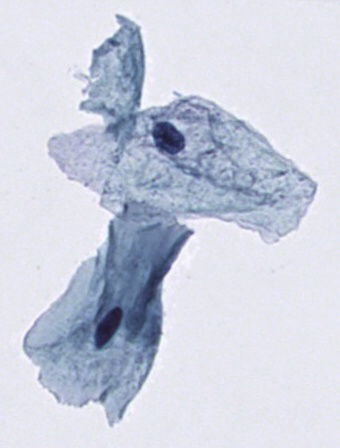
Urine cytology, liquid-based preparation, Papanicolaou stain.
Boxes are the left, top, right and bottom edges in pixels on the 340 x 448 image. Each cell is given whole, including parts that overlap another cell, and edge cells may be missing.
Superficial squamous epithelial cell at left=77, top=11, right=147, bottom=148
Superficial squamous epithelial cell at left=48, top=96, right=316, bottom=244
Superficial squamous epithelial cell at left=22, top=202, right=192, bottom=426
Cells identified: 3 superficial squamous cells.